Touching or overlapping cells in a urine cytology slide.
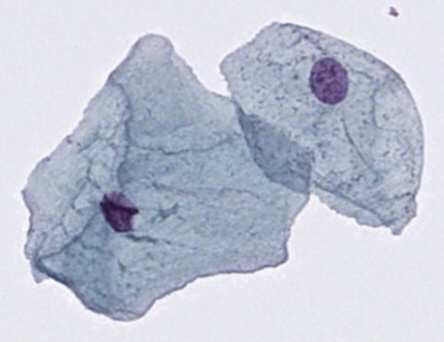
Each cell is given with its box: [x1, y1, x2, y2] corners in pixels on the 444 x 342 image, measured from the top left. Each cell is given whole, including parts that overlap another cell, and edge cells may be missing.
Superficial squamous cells: [220, 23, 424, 235]; [22, 33, 312, 321]
In this view: 2 superficial squamous cells.